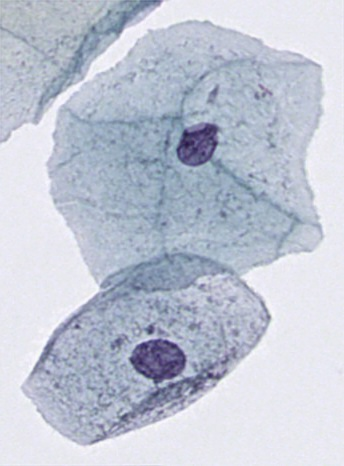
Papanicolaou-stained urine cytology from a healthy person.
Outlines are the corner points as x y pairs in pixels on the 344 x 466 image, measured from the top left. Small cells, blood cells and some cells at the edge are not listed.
- [318 63 298 53 271 49 254 37 222 29 206 21 184 21 169 28 152 29 141 36 116 67 86 82 71 100 60 107 54 128 54 150 46 167 50 175 50 195 56 209 74 231 84 261 102 293 133 296 157 291 175 291 190 286 205 275 242 275 254 267 268 265 282 255 309 253 317 248 324 233 314 207 311 187 305 177 304 159 308 144 322 119 324 84 322 69]: superficial squamous cell
- [263 298 228 267 204 255 170 253 132 265 116 273 91 300 60 324 22 384 22 391 57 432 82 445 94 445 103 439 117 437 170 418 213 390 220 379 251 354 270 325 270 313]: superficial squamous cell
Cells identified: 2 superficial squamous cells.